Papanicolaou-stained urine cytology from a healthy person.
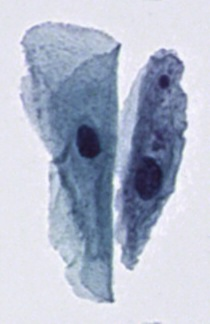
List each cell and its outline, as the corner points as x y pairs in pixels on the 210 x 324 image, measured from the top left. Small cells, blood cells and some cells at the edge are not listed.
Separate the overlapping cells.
In this view: 2 superficial squamous cells.
1. Superficial squamous epithelial cell: [46 22 33 27 21 40 27 71 19 88 30 124 51 155 48 237 52 247 65 262 65 278 75 294 87 300 111 304 115 226 111 204 115 155 119 140 119 45 115 39 100 30 75 24]
2. Superficial squamous epithelial cell: [171 50 159 50 149 58 135 80 125 109 131 124 131 150 121 169 121 181 117 191 119 215 115 232 121 249 121 262 128 270 133 270 138 263 160 212 175 190 175 179 185 150 187 95 181 88 185 70 179 56]